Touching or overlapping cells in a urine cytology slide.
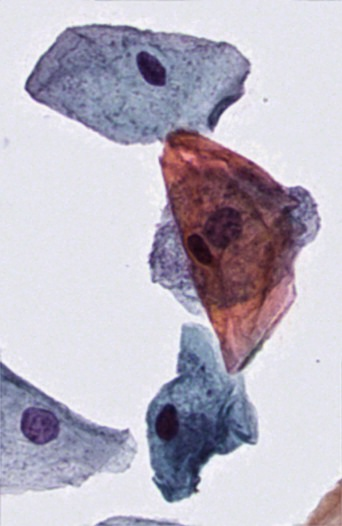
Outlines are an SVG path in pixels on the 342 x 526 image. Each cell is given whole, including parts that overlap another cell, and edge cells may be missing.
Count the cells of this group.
In this view: 3 superficial squamous cells.
1. Superficial squamous cell: d="M25 83L26 92L41 104L83 123L120 145H151L162 141L175 147H187L211 135L224 110L243 96L245 79L251 71V64L241 51L221 41H209L179 33L145 31L127 25H80L64 30L57 37L56 42L37 61Z"
2. Superficial squamous cell: d="M178 127L163 141L159 157L167 189V205L155 233L149 257L151 277L157 284L170 290L187 309L202 311L217 334L226 369L241 373L271 337L295 302V259L302 248L315 239L321 221L315 200L307 189L283 187L271 175L237 152L191 129Z"
3. Superficial squamous cell: d="M197 323L184 325L177 357V374L161 387L145 412V434L153 481L170 503L187 498L198 489L201 470L210 458L227 454L240 445H253L259 439V418L245 391L241 369L227 362L210 332Z"